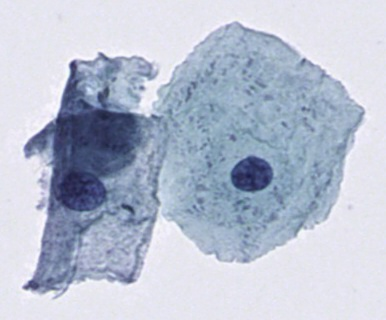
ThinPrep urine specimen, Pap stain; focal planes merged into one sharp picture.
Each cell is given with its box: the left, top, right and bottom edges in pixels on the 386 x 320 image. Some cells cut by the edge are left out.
Superficial squamous cell at left=141, top=21, right=366, bottom=264
Superficial squamous cell at left=27, top=110, right=165, bottom=294
Cells identified: 2 superficial squamous cells.